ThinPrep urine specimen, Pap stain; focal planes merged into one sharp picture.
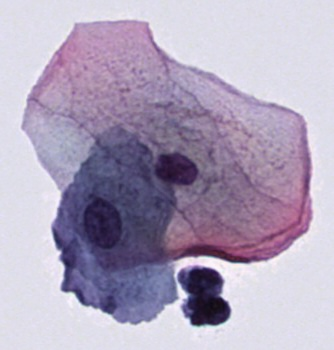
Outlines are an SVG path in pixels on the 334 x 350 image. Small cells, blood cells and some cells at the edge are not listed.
Superficial squamous epithelial cell at d="M73 27L71 35L56 51L29 93L23 129L35 145L41 165L49 171L57 185L64 191H76L85 197L115 230L111 246L113 256L121 261L135 263L175 261L184 257H215L233 263H256L277 256L306 232L313 221V205L309 195V178L313 163L307 141V123L299 113L245 95L211 72L177 63L158 46L145 21H95L78 23Z"
Superficial squamous epithelial cell at d="M113 127L97 142L72 184L63 191L51 231L59 247L61 260L67 268L63 280L64 289L76 296L83 305L97 307L120 323L136 325L155 319L162 308L179 294L173 275V263L165 250V231L173 215L175 201L146 142L127 129Z"
In this view: 2 superficial squamous cells.